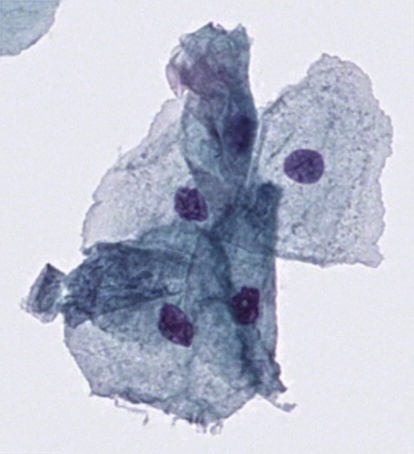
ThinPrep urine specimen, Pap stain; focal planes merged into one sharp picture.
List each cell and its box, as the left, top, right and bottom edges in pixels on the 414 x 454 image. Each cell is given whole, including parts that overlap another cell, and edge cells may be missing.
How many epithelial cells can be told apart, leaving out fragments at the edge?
In this view: 5 superficial squamous cells.
Superficial squamous cells: left=163, top=24, right=258, bottom=224; left=218, top=55, right=393, bottom=267; left=81, top=98, right=257, bottom=332; left=181, top=179, right=291, bottom=409; left=61, top=230, right=274, bottom=429